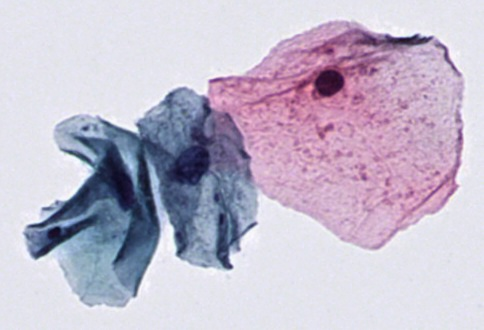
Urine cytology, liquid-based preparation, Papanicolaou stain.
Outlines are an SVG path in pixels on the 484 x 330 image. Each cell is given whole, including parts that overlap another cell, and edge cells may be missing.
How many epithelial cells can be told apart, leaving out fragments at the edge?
2 superficial squamous cells.
Superficial squamous cell at d="M208 79L207 93L197 107L190 125V143L208 168L215 174L236 176L251 181L272 199L314 220L347 244L374 252L387 241L401 237L413 227L424 223L457 192L465 144L463 106L467 84L459 69L450 63L448 47L433 35L415 34L401 37L374 33L352 21H332L278 43L262 62L250 70Z"
Superficial squamous cell at d="M176 87L139 121L140 145L144 156L158 173L160 205L176 233L179 258L193 265L230 271L232 257L240 246V239L255 225L258 214V187L254 166L246 150L244 135L232 117L188 87Z"